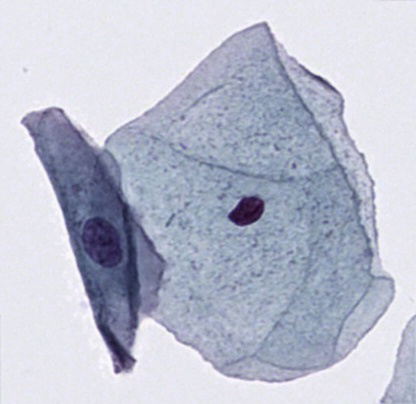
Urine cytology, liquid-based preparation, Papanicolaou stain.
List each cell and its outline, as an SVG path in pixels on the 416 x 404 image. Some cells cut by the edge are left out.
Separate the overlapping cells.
In this view: 2 superficial squamous cells.
1. Superficial squamous epithelial cell: d="M259 22L232 34L214 52H210L152 110L126 123L106 138L94 164L90 200L96 209L113 217L130 244L136 271L134 309L138 316H149L172 332L178 342L196 350L226 377L262 382H291L324 370L353 351L390 306L394 296V279L380 264L374 189L366 162L353 144L344 124L343 96L330 82L312 74L290 57L275 40L269 24Z"
2. Superficial squamous epithelial cell: d="M30 112L22 118V124L34 141L37 156L60 200L74 258L94 312V322L112 354L115 370L119 374H129L134 369L132 346L141 317L140 302L144 296L152 297L156 293L162 267L148 248L142 227L120 186V168L114 156L98 146L87 131L73 123L62 108Z"